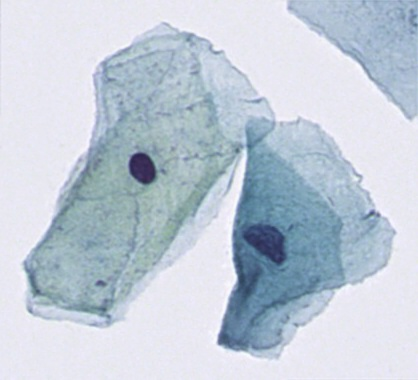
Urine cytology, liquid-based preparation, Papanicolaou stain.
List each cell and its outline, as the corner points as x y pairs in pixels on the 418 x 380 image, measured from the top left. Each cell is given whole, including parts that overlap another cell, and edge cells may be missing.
1. Superficial squamous cell: [208 39 181 32 171 25 159 24 97 66 93 76 95 126 91 142 63 184 49 230 23 263 23 270 27 274 25 303 32 315 95 328 108 328 123 319 131 303 143 294 152 279 163 268 185 254 207 228 226 198 231 186 233 168 240 161 244 150 249 144 265 140 272 130 275 118 268 102 254 89 246 75 234 67 226 55]
2. Superficial squamous cell: [304 114 293 122 274 122 251 116 247 122 250 161 232 236 232 253 238 283 229 297 226 321 217 341 218 346 228 351 273 359 284 358 291 342 298 337 301 326 323 313 336 291 342 288 356 288 371 281 381 272 395 249 396 235 393 227 363 191 362 177 340 156 328 133]
In this view: 2 superficial squamous cells.